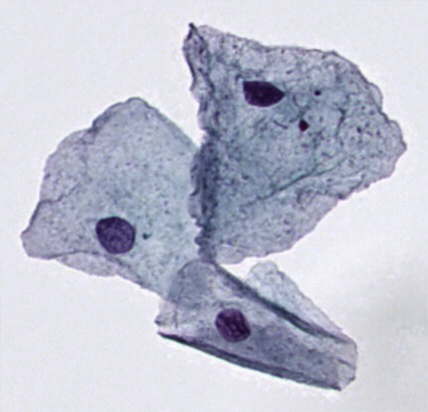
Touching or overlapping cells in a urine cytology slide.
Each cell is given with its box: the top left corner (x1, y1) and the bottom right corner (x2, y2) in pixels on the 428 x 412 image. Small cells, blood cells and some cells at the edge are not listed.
- x1=182, y1=26, x2=406, y2=264: superficial squamous epithelial cell
- x1=22, y1=97, x2=220, y2=304: superficial squamous epithelial cell
- x1=154, y1=255, x2=358, y2=392: superficial squamous epithelial cell
Cells identified: 3 superficial squamous cells.